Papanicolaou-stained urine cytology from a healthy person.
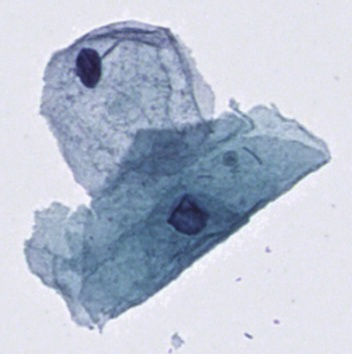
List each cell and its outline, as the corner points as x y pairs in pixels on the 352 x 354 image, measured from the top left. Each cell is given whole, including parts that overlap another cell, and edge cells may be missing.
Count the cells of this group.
2 superficial squamous cells.
Superficial squamous cell at [165 27 137 21 104 25 56 52 44 70 40 112 54 133 60 152 72 169 76 181 94 197 103 197 135 187 154 189 160 183 180 177 216 143 218 130 214 119 214 93 203 79 186 45]
Superficial squamous cell at [327 146 300 124 269 105 258 105 244 115 227 113 217 119 185 127 150 129 138 135 120 169 89 204 79 209 70 209 62 203 53 203 36 212 34 231 24 245 24 257 30 271 42 283 56 289 63 296 75 322 83 327 98 329 106 321 142 304 158 293 184 269 239 230 254 212 290 190 308 173 324 167 330 160]